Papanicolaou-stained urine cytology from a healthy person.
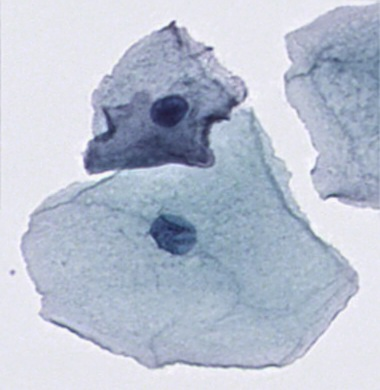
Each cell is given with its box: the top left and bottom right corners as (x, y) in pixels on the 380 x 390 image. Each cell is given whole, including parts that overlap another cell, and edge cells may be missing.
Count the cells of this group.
In this view: 2 superficial squamous cells.
Superficial squamous cells: (82, 23), (248, 173); (20, 104), (360, 369)